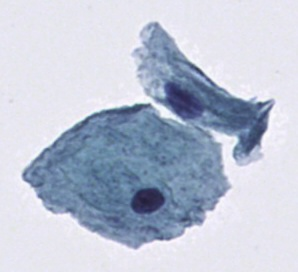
ThinPrep urine specimen, Pap stain; focal planes merged into one sharp picture.
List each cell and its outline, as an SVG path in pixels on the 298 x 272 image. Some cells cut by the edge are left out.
- d="M143 26V43L133 52V58L137 67V78L150 99L187 124L238 139L239 144L233 152L236 163L253 164L259 161L263 154L261 138L267 127L273 102H246L231 96L188 61L173 38L160 25L149 22Z": superficial squamous epithelial cell
- d="M147 102L103 110L87 117L43 150L23 170V180L37 190L51 212L71 214L90 231L134 249L149 242L175 239L187 228L203 224L221 196L231 188V182L223 170L221 146L213 134L205 128L164 118L154 105Z": superficial squamous epithelial cell
In this view: 2 superficial squamous cells.